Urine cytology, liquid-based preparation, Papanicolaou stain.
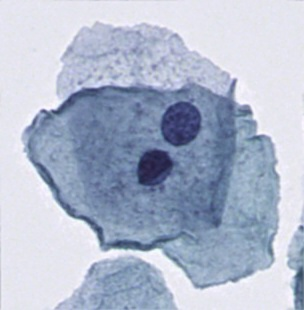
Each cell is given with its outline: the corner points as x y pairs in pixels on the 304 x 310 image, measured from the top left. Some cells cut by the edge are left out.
1. Superficial squamous epithelial cell: [76 31 66 53 60 58 62 68 56 77 55 91 59 102 66 107 65 129 75 156 86 210 96 220 105 224 146 227 175 225 211 215 211 202 230 166 236 144 237 79 191 41 150 24 123 27 94 21]
2. Superficial squamous epithelial cell: [234 102 192 85 149 89 84 89 66 96 53 109 37 112 24 125 19 139 21 149 32 164 37 178 54 197 59 208 71 218 86 223 98 239 102 251 111 253 141 248 154 249 169 241 198 236 219 227 234 150 237 119]
3. Superficial squamous epithelial cell: [247 104 238 105 222 125 185 144 175 156 165 161 152 183 148 196 147 222 153 240 182 273 201 289 212 289 247 273 255 274 273 264 272 250 281 223 275 148 262 129 255 111]
Cells identified: 3 superficial squamous cells.